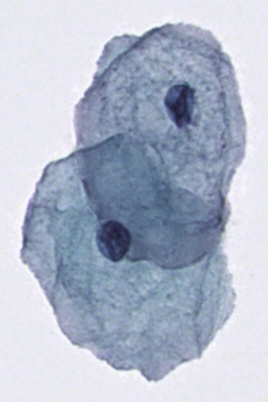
Touching or overlapping cells in a urine cytology slide.
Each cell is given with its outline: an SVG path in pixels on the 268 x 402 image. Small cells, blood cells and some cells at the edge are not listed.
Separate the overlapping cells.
In this view: 2 superficial squamous cells.
1. Superficial squamous cell: d="M187 23H168L150 29L142 37L121 35L111 40L98 59L94 81L74 109V135L78 151L72 156L82 175L89 201L98 215L104 240L114 250L134 259L148 261L161 269L185 267L221 243L230 217L228 189L246 152V120L234 67L212 34Z"
2. Superficial squamous cell: d="M116 135L47 165L24 217L20 257L36 275L40 287L54 307L58 324L71 342L90 350L111 367L120 371L138 369L149 380L158 381L178 364L197 359L203 354L220 327L232 315L236 293L226 253L222 248L223 227L202 211L200 204L189 192L169 180L157 157L141 140L128 135Z"